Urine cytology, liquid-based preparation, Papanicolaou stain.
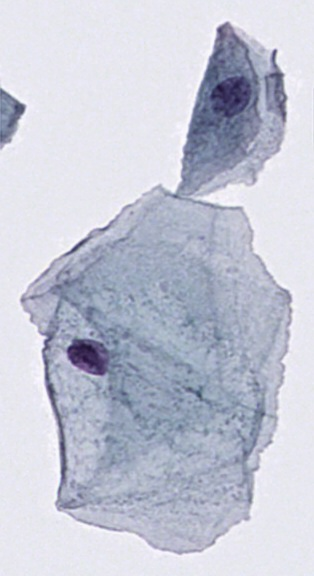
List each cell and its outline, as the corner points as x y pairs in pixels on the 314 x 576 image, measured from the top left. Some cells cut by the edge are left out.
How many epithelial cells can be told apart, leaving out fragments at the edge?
Cells identified: 2 superficial squamous cells.
Superficial squamous epithelial cell at [227 22 217 29 215 46 195 101 183 149 181 179 177 188 177 194 183 198 205 198 227 186 253 185 265 162 281 148 285 134 285 78 275 60 275 54]
Superficial squamous epithelial cell at [158 186 126 206 110 224 89 232 72 251 55 258 24 292 21 304 46 340 43 348 45 388 57 424 61 455 61 486 55 500 57 508 85 524 120 532 133 532 159 550 176 554 194 554 210 547 231 526 247 519 251 512 255 474 259 469 261 454 275 436 279 388 285 376 283 360 289 348 291 294 276 283 260 257 254 253 253 232 243 208 219 206 181 194 171 194 165 186]